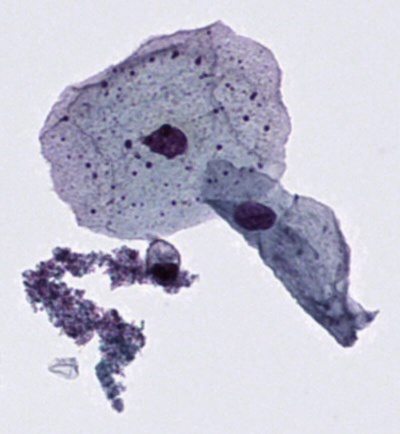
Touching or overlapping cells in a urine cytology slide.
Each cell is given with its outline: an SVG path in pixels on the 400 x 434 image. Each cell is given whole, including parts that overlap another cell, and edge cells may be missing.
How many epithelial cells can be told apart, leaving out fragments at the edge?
In this view: 2 superficial squamous cells.
Superficial squamous cell at d="M272 51L260 43L240 37L226 23L216 21L201 29H185L168 35H156L146 40L122 62L65 88L50 109L42 127L40 151L50 164V176L56 195L74 211L79 225L89 231L116 239L168 237L180 229L202 224L215 215L227 219L242 205L262 199L284 172L286 141L292 129L290 115L280 95L282 71Z"
Superficial squamous cell at d="M214 160L202 181L204 197L214 213L226 220L255 248L302 309L328 329L342 346L352 347L359 330L370 325L376 314L348 294L352 252L333 211L313 198L292 195L278 185V179L273 173L264 169L239 166L226 157Z"